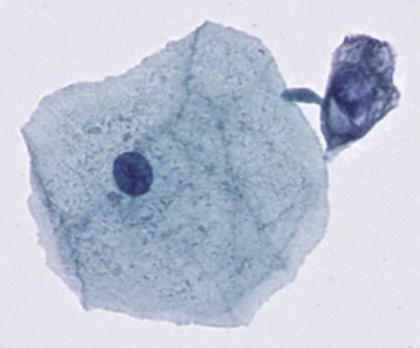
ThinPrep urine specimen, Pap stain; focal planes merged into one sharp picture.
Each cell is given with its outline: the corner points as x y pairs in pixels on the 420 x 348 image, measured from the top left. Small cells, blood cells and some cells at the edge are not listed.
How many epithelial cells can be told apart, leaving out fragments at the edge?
In this view: 2 superficial squamous cells.
1. Superficial squamous epithelial cell: [367 34 348 36 332 54 326 96 320 107 320 129 328 156 331 158 366 136 390 110 400 104 400 92 393 82 396 50 391 44]
2. Superficial squamous epithelial cell: [258 39 235 28 221 26 216 22 205 22 187 37 168 43 160 52 150 55 130 72 96 82 72 84 47 95 23 126 22 135 30 154 32 184 28 206 38 224 38 241 46 252 48 266 77 293 82 306 87 310 102 308 144 320 165 320 180 325 202 324 219 328 244 326 254 318 257 309 277 289 294 278 305 257 322 240 330 214 328 174 322 146 302 110 288 96 284 78 271 52]